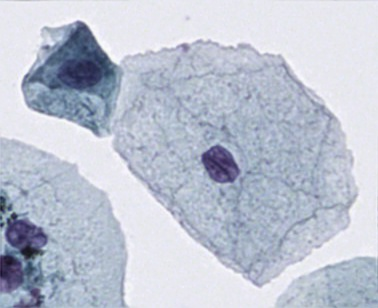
ThinPrep urine specimen, Pap stain; focal planes merged into one sharp picture.
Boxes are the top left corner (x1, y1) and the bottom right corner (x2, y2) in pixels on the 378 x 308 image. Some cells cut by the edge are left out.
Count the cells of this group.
Cells identified: 3 superficial squamous cells.
Superficial squamous cells: x1=22, y1=22, x2=123, y2=138; x1=113, y1=40, x2=358, y2=286; x1=1, y1=138, x2=127, y2=307